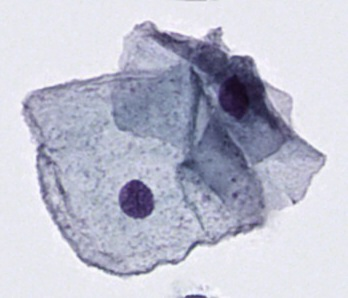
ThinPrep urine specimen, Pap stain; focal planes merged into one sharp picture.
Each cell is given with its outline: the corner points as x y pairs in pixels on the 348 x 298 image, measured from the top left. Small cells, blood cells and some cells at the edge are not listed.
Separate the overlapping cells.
In this view: 2 superficial squamous cells.
Superficial squamous cell at [128 31 117 70 111 113 130 132 177 145 187 169 213 188 234 217 246 223 259 224 275 210 287 209 305 198 314 174 323 169 326 158 323 152 312 148 292 132 292 95 288 90 267 85 261 79 253 58 229 51 223 41 223 30 220 27 211 28 199 37 192 37 174 29 155 29 149 21 139 21]
Superficial squamous cell at [181 62 157 69 124 69 112 75 75 79 31 91 22 101 24 120 38 145 36 173 46 209 62 237 80 260 117 277 135 277 162 265 182 262 197 245 212 246 234 235 256 230 264 226 270 217 264 187 221 117 207 109 200 81 193 69]